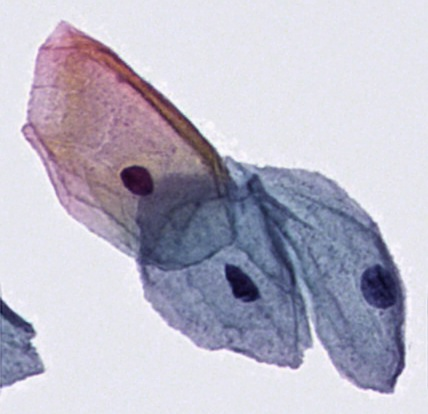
Urine cytology, liquid-based preparation, Papanicolaou stain.
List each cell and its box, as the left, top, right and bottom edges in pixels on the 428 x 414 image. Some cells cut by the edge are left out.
Superficial squamous cells: left=22, top=21, right=242, bottom=269; left=237, top=167, right=406, bottom=393; left=136, top=163, right=312, bottom=369
Cells identified: 3 superficial squamous cells.